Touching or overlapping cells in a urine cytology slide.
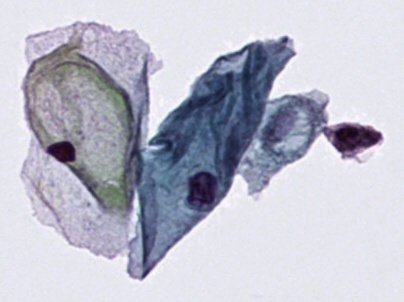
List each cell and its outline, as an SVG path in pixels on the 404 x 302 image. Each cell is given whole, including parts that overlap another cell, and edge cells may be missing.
Superficial squamous epithelial cell at d="M289 38L257 41L238 53L219 58L193 83L188 99L164 119L136 161L138 238L128 252V274L135 280L145 278L227 193L264 121L272 83L281 68L294 55V44Z"
Superficial squamous epithelial cell at d="M76 23L66 27L57 46L39 56L26 71L22 82L24 117L34 136V142L20 176L30 197L32 211L40 223L58 230L75 247H82L101 257L117 259L128 251L132 240L134 200L146 174L144 144L148 125V73L152 56L135 31H114L99 23Z"
Superficial squamous epithelial cell at d="M327 94L308 91L277 99L245 95L240 106L224 123L220 134L218 164L223 173L229 177L239 174L249 194L254 197L260 195L275 173L306 155L323 133L330 101Z"
Cells identified: 3 superficial squamous cells.